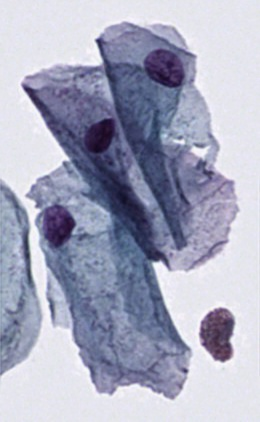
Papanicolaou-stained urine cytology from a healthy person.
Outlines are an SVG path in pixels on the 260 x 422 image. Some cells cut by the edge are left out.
1. Superficial squamous epithelial cell: d="M104 29L98 37V49L116 110L130 143L140 152L149 153L154 150H168L178 139L188 146L206 151L214 159L218 144L212 135L210 114L205 101L194 86L196 57L185 46L182 35L173 26L164 23L148 27L118 23Z"
2. Superficial squamous epithelial cell: d="M24 77L23 90L39 109L48 129L85 179L93 199L136 241L148 259L169 269L190 271L220 254L230 237V225L238 215L236 191L230 180L171 139L168 131L174 103L142 65L132 61L106 59L102 64L92 67L56 65Z"
3. Superficial squamous epithelial cell: d="M64 163L50 175L37 180L28 193L30 201L35 202L40 209L36 216V227L52 275L48 301L50 317L53 322L71 327L82 360L92 373L94 387L108 395L120 386L142 385L166 398L174 399L180 395L188 377L192 351L178 335L162 297L153 266L156 252L146 218L128 189L119 180L103 171L88 169L72 161Z"
Cells identified: 3 superficial squamous cells.